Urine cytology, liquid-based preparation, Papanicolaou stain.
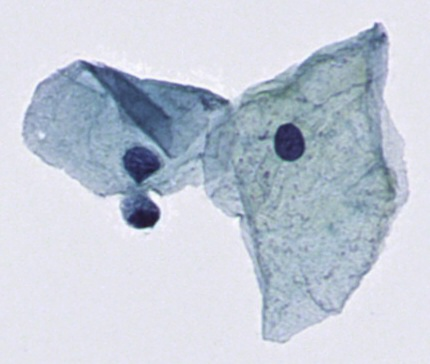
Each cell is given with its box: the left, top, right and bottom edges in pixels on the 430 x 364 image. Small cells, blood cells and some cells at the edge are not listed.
Superficial squamous cells: left=23, top=60, right=239, bottom=196; left=201, top=24, right=409, bottom=344
In this view: 2 superficial squamous cells.